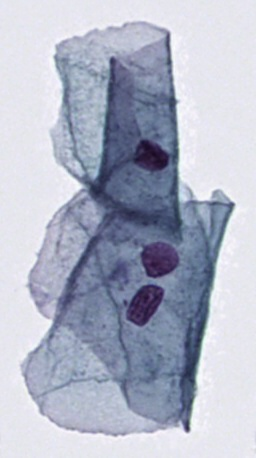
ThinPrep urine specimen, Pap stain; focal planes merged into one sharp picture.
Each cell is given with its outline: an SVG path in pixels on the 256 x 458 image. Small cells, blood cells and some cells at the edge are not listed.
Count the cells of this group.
Cells identified: 2 superficial squamous cells.
Superficial squamous epithelial cell at d="M61 41L55 49L54 61L62 81V103L58 120L50 130L56 161L87 186L106 216L160 237H172L180 222V203L190 198V193L183 192L178 179L180 147L169 33L163 27L142 21H130L124 25L97 29L82 37H70Z"
Superficial squamous epithelial cell at d="M117 164L98 173L71 195L53 215L39 245L31 273L30 292L36 306L48 318L50 328L37 341L25 360L26 382L36 406L54 421L69 429L91 435L162 430L179 432L194 425L199 369L209 336L217 273L233 224L235 200L233 192L226 186H219L213 194L206 195L187 190L170 175L130 164Z"